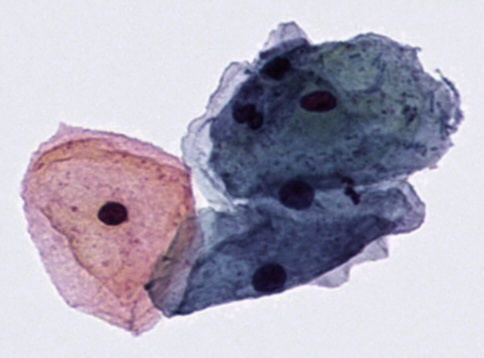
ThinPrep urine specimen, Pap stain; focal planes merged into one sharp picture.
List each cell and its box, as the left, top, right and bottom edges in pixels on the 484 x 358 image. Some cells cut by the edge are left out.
Superficial squamous cells: left=210, top=34, right=452, bottom=200; left=183, top=24, right=428, bottom=289; left=20, top=125, right=202, bottom=335; left=149, top=204, right=396, bottom=320
In this view: 4 superficial squamous cells.